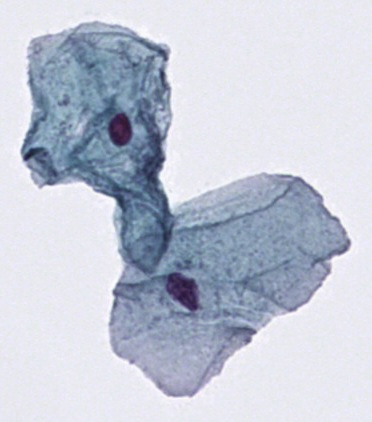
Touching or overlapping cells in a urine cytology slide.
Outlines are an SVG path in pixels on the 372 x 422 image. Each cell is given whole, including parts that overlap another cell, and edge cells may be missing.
1. Superficial squamous cell: d="M47 31L28 41L26 46L28 83L33 94V110L19 156L28 164L36 188L79 182L87 184L103 196L115 197L116 205L113 218L119 254L125 263L153 278L170 245L172 232L177 224L176 217L168 210L159 184V176L165 170L167 162L166 137L173 123V88L165 75L172 49L145 40L121 24L102 21L74 25L60 32Z"
2. Superficial squamous cell: d="M304 179L293 175L259 173L232 181L224 187L176 205L172 212L162 213L142 231L120 240L118 249L125 267L116 281L112 295L114 301L108 326L112 351L122 359L134 363L164 394L170 397H192L219 373L228 357L246 344L257 329L264 327L276 315L290 313L308 302L331 273L333 257L350 249V237L338 219L328 211L322 195Z"
2 superficial squamous cells.